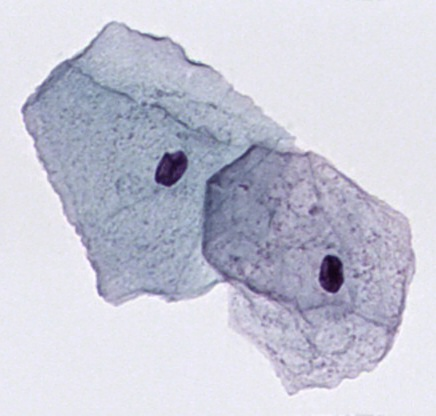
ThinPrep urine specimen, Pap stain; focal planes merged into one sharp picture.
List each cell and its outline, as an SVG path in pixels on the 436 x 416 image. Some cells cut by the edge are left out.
1. Superficial squamous cell: d="M22 106L24 125L34 139L38 160L62 201L64 216L84 244L88 262L96 273V288L101 297L112 305L120 306L142 294H154L168 302L198 298L222 280L233 282L242 279L266 255L299 238L315 235L324 224V213L306 182L302 154L287 131L269 119L252 99L231 87L208 64L193 62L178 44L166 36L138 32L128 28L126 24L112 22L92 40L86 50L56 66Z"
2. Superficial squamous cell: d="M252 148L230 162L210 184L204 210L202 250L206 260L230 286V328L252 342L266 356L284 390L289 394H296L306 388H336L342 380L356 378L364 372L374 370L394 346L406 308L408 289L416 272L410 222L404 214L380 198L363 191L356 182L318 154L300 152L295 148Z"
2 superficial squamous cells.